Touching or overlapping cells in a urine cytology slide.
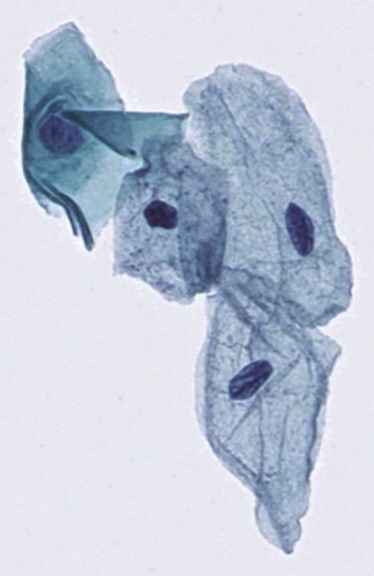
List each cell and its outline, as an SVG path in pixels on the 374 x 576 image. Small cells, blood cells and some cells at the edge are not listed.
1. Superficial squamous epithelial cell: d="M64 24L52 28L31 42L25 51L23 166L28 185L40 208L45 213L66 217L76 238L83 239L84 250L88 253L94 248L108 224L134 203L139 168L133 158V127L126 115L112 69L76 29L79 27Z"
2. Superficial squamous epithelial cell: d="M222 64L207 78L195 81L183 94V103L189 113L186 140L180 144L150 148L145 152V160L156 167L162 176L163 193L173 210L177 232L175 266L185 282L197 292H226L285 322L308 328H321L346 311L351 303L353 290L351 256L337 236L331 170L325 146L309 112L284 81L274 74L246 64Z"
3. Superficial squamous epithelial cell: d="M180 116L164 133L148 141L141 152L142 164L128 173L121 185L113 212V268L119 275L131 276L145 282L168 300L189 304L197 294L215 288L221 275L227 239L229 180L220 169L203 162L191 150L185 140L187 120Z"
4. Superficial squamous epithelial cell: d="M222 270L217 274L216 292L208 298L205 306L207 333L205 344L195 364V413L199 426L217 458L256 496L255 522L259 532L270 543L289 554L301 536V520L309 508V480L323 442L329 380L341 348L334 339L319 331L307 318L301 304L285 294L269 276L245 270Z"
4 superficial squamous cells.